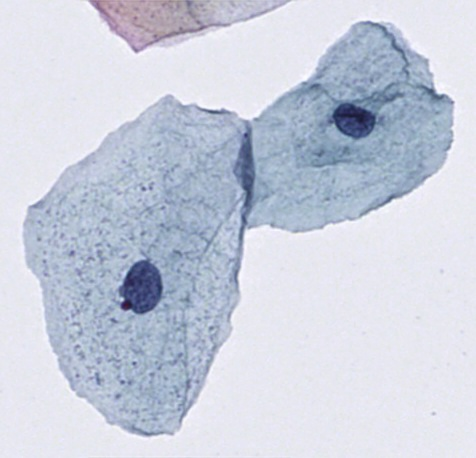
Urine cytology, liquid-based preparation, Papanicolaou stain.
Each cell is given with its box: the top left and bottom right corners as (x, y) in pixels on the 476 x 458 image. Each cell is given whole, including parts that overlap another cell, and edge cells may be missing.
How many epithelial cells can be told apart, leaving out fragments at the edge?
2 superficial squamous cells.
Superficial squamous epithelial cell at (234, 21), (454, 233)
Superficial squamous epithelial cell at (22, 95), (256, 437)